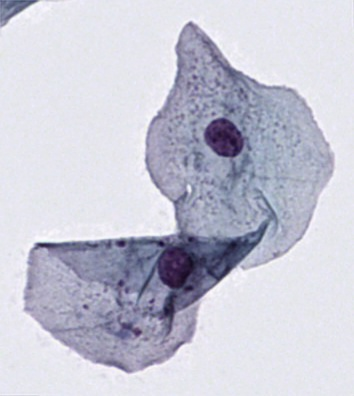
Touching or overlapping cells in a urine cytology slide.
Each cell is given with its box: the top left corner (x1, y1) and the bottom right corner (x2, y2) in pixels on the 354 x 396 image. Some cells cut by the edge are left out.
Superficial squamous cells: x1=145, y1=22, x2=335, y2=268; x1=23, y1=230, x2=255, y2=372
Cells identified: 2 superficial squamous cells.